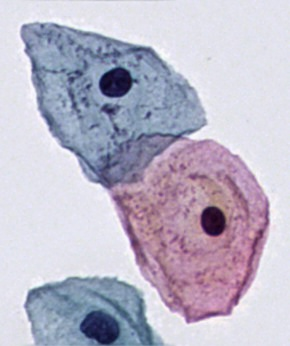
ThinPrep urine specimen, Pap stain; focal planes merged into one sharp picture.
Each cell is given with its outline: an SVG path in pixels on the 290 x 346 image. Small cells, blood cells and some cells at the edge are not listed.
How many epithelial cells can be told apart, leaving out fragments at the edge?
Cells identified: 2 superficial squamous cells.
- d="M22 27L21 38L31 63V80L37 94V109L55 141L77 156L84 176L91 182L111 187L137 178L175 140L191 135L207 123L197 91L151 47L124 43L104 35L61 27L55 23H25Z": superficial squamous epithelial cell
- d="M127 141L111 156L101 181L109 191L142 277L158 290L163 303L170 310L181 314L190 323L231 314L253 285L259 271L261 253L271 229L269 199L246 164L219 142L211 139L195 141L165 133H149Z": superficial squamous epithelial cell